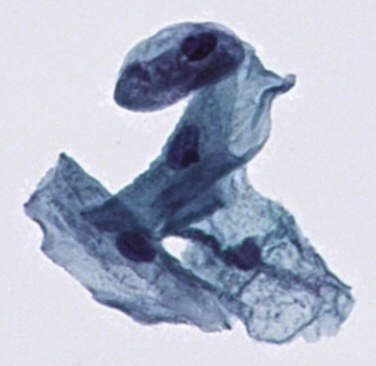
Touching or overlapping cells in a urine cytology slide.
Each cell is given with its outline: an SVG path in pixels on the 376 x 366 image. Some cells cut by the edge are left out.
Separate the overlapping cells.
Cells identified: 4 superficial squamous cells.
1. Superficial squamous cell: d="M247 45L232 31L217 23L170 25L141 41L128 53L116 82L114 101L128 111L150 113L170 106L190 92L217 83L232 74L245 55Z"
2. Superficial squamous cell: d="M248 45L223 54L211 66L202 84L189 99L179 124L168 137L162 157L119 195V200L132 213L134 223L148 234L166 237L202 221L220 209L226 202L220 192L221 184L242 170L268 140L270 105L277 96L294 85V77L278 75L264 69Z"
3. Superficial squamous cell: d="M133 215L134 223L152 237H180L186 241L180 253V265L184 271L208 287L220 305L243 324L254 341L270 345H288L296 339L314 343L337 334L354 309V297L349 286L326 267L300 233L298 224L288 209L251 188L244 172V163L234 156L218 155L206 159L178 175L158 195L150 223Z"
4. Superficial squamous cell: d="M62 155L43 177L24 207V213L36 221L44 232L42 253L80 281L97 302L128 313L138 323L192 325L205 333H221L230 328L234 323L233 315L217 290L186 270L178 257L163 248L159 235L148 227L123 196H112L105 186L90 177L75 160Z"